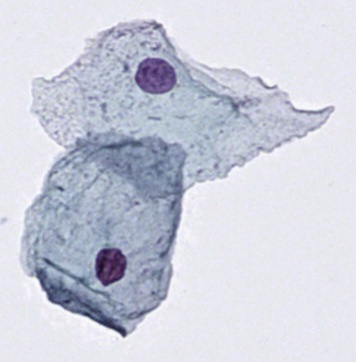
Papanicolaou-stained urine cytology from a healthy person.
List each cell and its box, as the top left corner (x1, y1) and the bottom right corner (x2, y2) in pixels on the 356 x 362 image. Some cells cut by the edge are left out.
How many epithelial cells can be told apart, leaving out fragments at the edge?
2 superficial squamous cells.
Superficial squamous cells: x1=32, y1=19, x2=334, y2=201; x1=20, y1=131, x2=188, y2=336